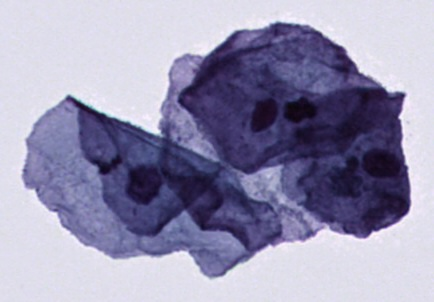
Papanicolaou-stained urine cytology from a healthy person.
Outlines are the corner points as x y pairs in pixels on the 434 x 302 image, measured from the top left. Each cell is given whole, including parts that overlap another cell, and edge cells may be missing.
Superficial squamous epithelial cell at [179 97 180 109 194 122 212 149 236 171 250 177 267 174 290 154 306 150 315 144 346 156 348 149 355 143 379 136 391 129 401 119 407 106 406 97 400 88 365 72 355 56 344 49 336 36 291 22 274 22 263 28 238 28 197 68]
Superficial squamous epithelial cell at [174 58 170 65 164 103 163 175 167 186 195 223 206 232 240 239 259 254 312 244 325 236 336 223 348 194 357 181 363 161 363 135 353 108 335 94 279 74 240 55 198 50]
Superficial squamous epithelial cell at [324 88 302 103 293 117 283 159 281 189 285 197 304 206 319 220 369 239 369 235 394 225 413 204 410 179 401 154 405 91 401 88 370 84]
Superficial squamous epithelial cell at [25 145 21 183 29 192 32 189 35 190 45 208 58 212 59 226 66 236 77 241 82 250 98 257 136 261 191 254 205 273 213 278 221 278 246 259 280 244 287 234 286 221 280 209 270 202 251 200 229 167 220 159 141 131 72 99 63 98 43 114 32 128]
Cells identified: 4 superficial squamous cells.